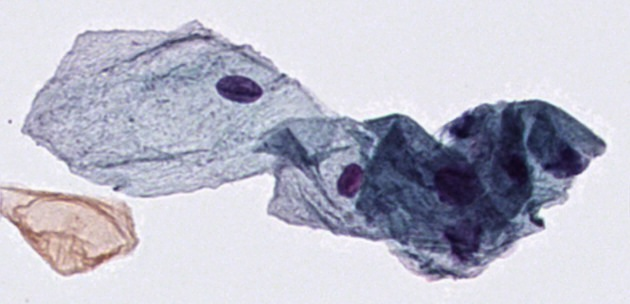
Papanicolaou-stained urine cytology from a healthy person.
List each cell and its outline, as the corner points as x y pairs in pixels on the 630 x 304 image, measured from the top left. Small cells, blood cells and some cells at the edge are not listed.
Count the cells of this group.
Cells identified: 3 superficial squamous cells.
1. Superficial squamous cell: [345 119 328 113 306 87 279 71 272 61 246 44 237 46 201 23 190 22 172 32 91 30 82 33 63 56 54 76 33 100 23 132 55 154 80 178 128 196 146 197 216 188 221 184 271 172 281 164 308 168 327 156 334 148]
2. Superficial squamous cell: [520 94 512 98 504 108 494 164 496 191 501 196 518 201 540 217 542 211 565 198 573 183 608 149 609 140 603 132 570 116 552 103]
3. Superficial squamous cell: [489 195 481 174 459 152 443 147 415 120 401 114 389 114 364 122 336 116 295 118 272 130 263 140 264 148 275 157 271 168 275 190 267 206 267 213 292 226 327 228 335 234 359 236 372 242 405 242 423 236 452 220 477 214 488 203]